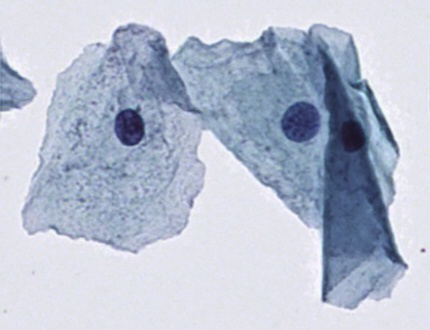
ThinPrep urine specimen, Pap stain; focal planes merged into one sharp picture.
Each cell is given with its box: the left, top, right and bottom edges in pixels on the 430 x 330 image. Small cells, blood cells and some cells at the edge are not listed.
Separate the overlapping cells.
In this view: 3 superficial squamous cells.
Superficial squamous cell at left=145, top=27, right=377, bottom=229
Superficial squamous cell at left=21, top=23, right=207, bottom=253
Superficial squamous cell at left=303, top=23, right=409, bottom=311